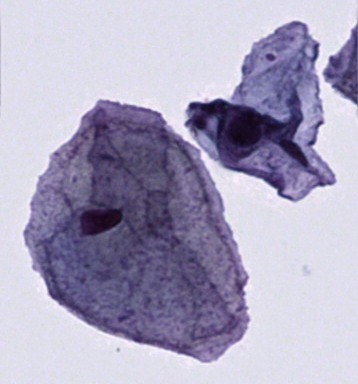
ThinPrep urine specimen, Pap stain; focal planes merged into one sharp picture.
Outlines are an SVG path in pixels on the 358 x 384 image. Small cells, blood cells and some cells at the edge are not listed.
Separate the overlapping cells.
2 superficial squamous cells.
- d="M289 22L251 48L241 66V82L230 100L216 98L208 102H193L185 111V128L193 140L213 159L231 170L260 178L282 199L297 202L306 197L313 188L332 185L335 174L315 150L318 130L323 123L321 89L313 68L319 47L303 23Z": superficial squamous epithelial cell
- d="M102 100L83 116L81 125L71 140L53 153L47 170L35 188L31 199V216L23 233L33 267L43 276L52 298L83 322L132 342L171 350L202 362H215L242 337L249 326V310L245 300L247 274L223 216V200L196 148L185 142L164 117L153 110Z": superficial squamous epithelial cell